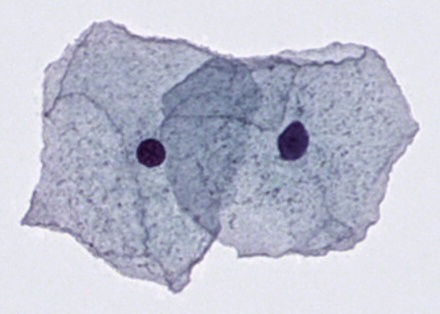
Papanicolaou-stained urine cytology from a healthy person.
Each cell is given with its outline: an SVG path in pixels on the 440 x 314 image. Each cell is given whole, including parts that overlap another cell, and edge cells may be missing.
Superficial squamous cell at d="M98 21L87 28L58 61L50 63L46 68L42 90V173L32 193L23 224L70 235L94 257L106 261L124 277L156 281L166 285L171 292L180 293L190 283L192 269L201 262L216 239L221 212L234 196L236 176L246 157L253 116L260 103V93L243 63L234 57L217 55L212 49L186 39L142 37L132 34L125 26L114 21Z"
Superficial squamous cell at d="M378 52L354 43H332L320 49H288L265 57L239 59L216 55L186 75L163 98L164 120L160 126V137L166 149L167 176L182 212L208 229L221 244L229 246L240 257L247 259L285 255L320 257L332 251H348L358 245L380 218V204L386 194L393 164L403 155L420 129L408 109V103L397 81Z"
In this view: 2 superficial squamous cells.